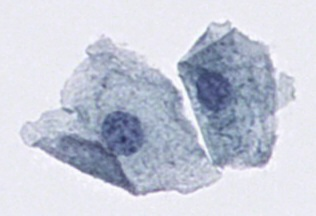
Touching or overlapping cells in a urine cytology slide.
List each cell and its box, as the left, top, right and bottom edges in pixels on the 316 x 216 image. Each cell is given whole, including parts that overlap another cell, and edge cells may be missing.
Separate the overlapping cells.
Cells identified: 2 superficial squamous cells.
- left=178, top=20, right=292, bottom=169: superficial squamous cell
- left=20, top=38, right=220, bottom=196: superficial squamous cell